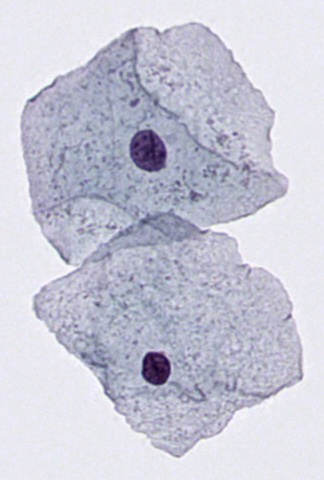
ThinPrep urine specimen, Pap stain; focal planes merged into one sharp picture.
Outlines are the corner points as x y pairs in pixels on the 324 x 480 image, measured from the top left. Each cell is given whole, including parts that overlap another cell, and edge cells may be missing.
1. Superficial squamous epithelial cell: [203 24 192 22 167 30 156 30 150 26 129 30 103 47 86 66 62 74 26 102 20 120 20 138 28 172 32 212 51 245 68 264 79 267 102 266 109 257 121 250 194 238 203 228 245 218 286 194 288 180 274 170 270 156 270 131 274 123 274 112 259 89 253 87 224 42]
2. Superficial squamous epithelial cell: [162 212 134 223 119 233 112 242 86 258 80 267 38 290 32 302 32 309 56 340 96 374 106 396 114 402 116 410 131 428 148 437 152 445 180 458 198 440 214 436 225 429 240 408 255 406 288 386 298 384 304 376 302 343 294 321 292 302 283 285 268 271 248 266 231 236 215 230 196 228 172 212]
In this view: 2 superficial squamous cells.